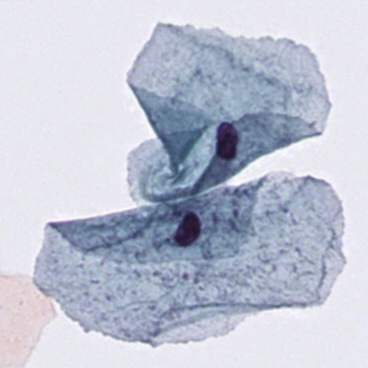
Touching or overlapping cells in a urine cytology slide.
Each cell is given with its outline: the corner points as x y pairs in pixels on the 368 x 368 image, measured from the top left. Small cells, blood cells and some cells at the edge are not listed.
1. Superficial squamous epithelial cell: [126 77 128 86 146 112 156 136 154 140 148 140 133 149 126 162 126 180 130 194 135 201 144 204 162 202 188 192 213 188 231 179 259 156 280 150 299 140 320 136 330 111 324 76 318 68 317 60 308 48 288 38 234 38 217 28 198 30 192 26 176 26 164 22 157 25]
2. Superficial squamous epithelial cell: [344 212 338 194 328 183 319 178 294 176 276 170 266 173 254 182 234 188 220 186 199 194 176 194 162 202 132 208 126 212 84 220 50 222 44 228 44 242 34 265 33 280 42 294 56 300 68 318 88 332 100 332 116 340 144 342 150 346 186 344 220 338 236 328 250 314 272 308 312 308 328 300 335 280 346 264 342 243 346 228]
Cells identified: 2 superficial squamous cells.